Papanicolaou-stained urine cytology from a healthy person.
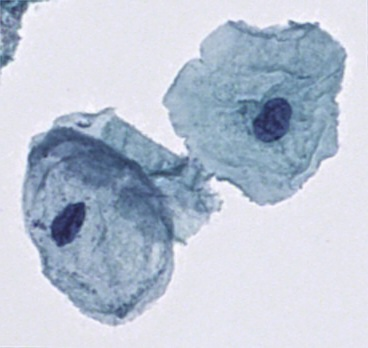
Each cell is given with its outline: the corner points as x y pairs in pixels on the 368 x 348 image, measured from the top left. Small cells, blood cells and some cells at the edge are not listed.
- [233 20 224 23 205 37 200 45 200 56 189 61 180 70 164 94 164 106 172 128 184 140 192 158 205 171 222 182 234 185 254 203 276 204 296 194 303 183 313 176 321 161 338 152 340 108 336 96 342 86 346 51 332 36 312 22 290 22 256 28 247 22]: superficial squamous cell
- [48 128 40 143 40 152 57 161 88 185 132 229 156 244 176 246 196 239 209 224 219 205 219 189 205 167 189 155 150 137 110 109 87 114 70 113]: superficial squamous cell
- [46 126 30 139 24 201 25 224 36 249 41 271 62 296 91 321 113 324 123 318 130 318 173 286 177 244 173 216 167 200 149 168 141 160 118 149 107 139 77 127]: superficial squamous cell
In this view: 3 superficial squamous cells.